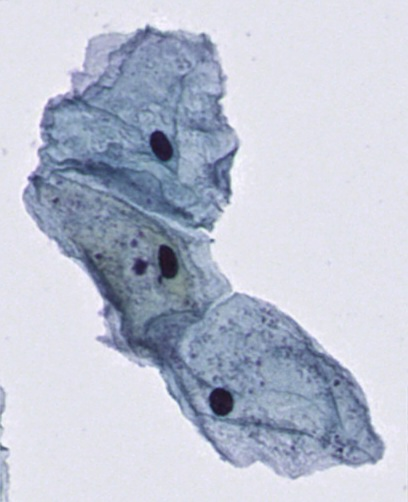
Touching or overlapping cells in a urine cytology slide.
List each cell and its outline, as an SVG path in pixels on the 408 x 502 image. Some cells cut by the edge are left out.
Superficial squamous epithelial cell at d="M94 37L88 44L84 67L72 74L73 89L66 94L48 99L40 120V137L43 142L41 160L58 169L84 176L116 197L150 213L166 217L181 227L209 231L219 221L232 199V167L240 147V140L222 110L227 82L216 45L203 33L182 29L158 31L150 25L130 35L105 33Z"
Superficial squamous epithelial cell at d="M43 146L38 152L39 164L30 173L22 194L26 210L42 231L56 241L60 250L88 273L102 294L106 333L100 342L118 349L136 365L161 367L175 355L187 334L207 316L214 305L230 295L232 287L212 257L210 236L202 229L144 209L126 197L120 189L126 174L88 160L64 156L54 147Z"
Superficial squamous epithelial cell at d="M152 323L148 345L152 362L164 378L166 388L202 437L224 460L234 466L247 467L261 461L278 474L295 479L336 465L360 467L381 459L384 442L370 422L366 395L352 373L331 357L297 322L264 300L243 293H232L206 310L174 311L164 314Z"
In this view: 3 superficial squamous cells.